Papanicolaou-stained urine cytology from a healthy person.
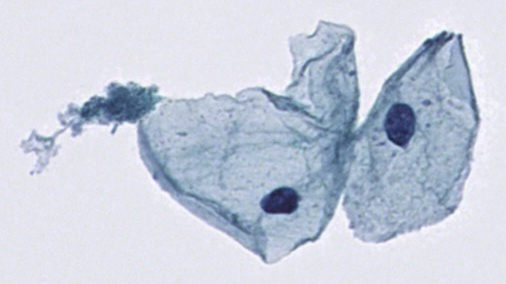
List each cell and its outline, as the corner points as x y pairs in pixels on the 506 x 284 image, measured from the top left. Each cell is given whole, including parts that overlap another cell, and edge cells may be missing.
- [341 24 323 22 315 32 292 39 294 87 283 94 275 94 254 86 235 96 206 94 201 98 164 98 137 124 139 154 155 182 181 206 253 250 267 264 279 262 295 248 314 242 320 237 334 215 355 158 359 78 353 53 355 36 350 28]: superficial squamous epithelial cell
- [457 33 441 32 419 46 412 57 386 79 362 125 353 134 339 141 333 150 333 166 341 181 345 214 354 234 360 240 377 244 401 234 415 232 424 226 435 225 453 214 461 204 465 181 471 170 475 142 481 128 481 112 473 91 471 69 465 58 463 40]: superficial squamous epithelial cell
In this view: 2 superficial squamous cells.